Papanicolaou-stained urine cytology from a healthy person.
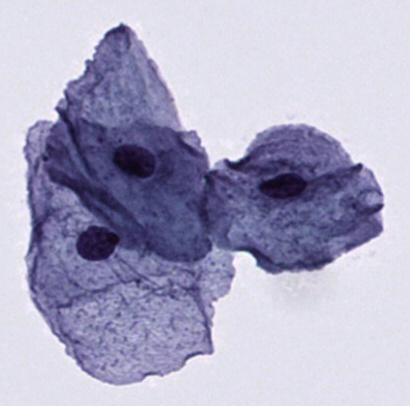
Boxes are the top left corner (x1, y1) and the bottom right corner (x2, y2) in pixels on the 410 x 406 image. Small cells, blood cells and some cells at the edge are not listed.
Superficial squamous epithelial cell at x1=43, y1=21, x2=212, y2=262
Superficial squamous epithelial cell at x1=195, y1=123, x2=384, y2=273
Superficial squamous epithelial cell at x1=22, y1=109, x2=245, y2=387
3 superficial squamous cells.